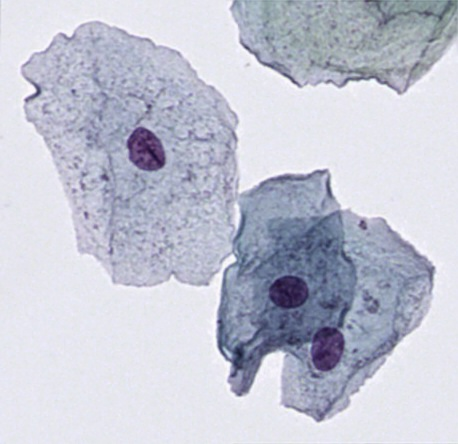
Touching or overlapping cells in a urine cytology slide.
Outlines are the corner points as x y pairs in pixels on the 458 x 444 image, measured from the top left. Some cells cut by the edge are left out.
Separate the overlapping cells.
Cells identified: 3 superficial squamous cells.
1. Superficial squamous epithelial cell: [58 34 49 48 33 54 21 68 21 76 36 88 25 98 23 112 44 137 53 156 72 210 77 249 81 254 97 258 111 280 121 286 155 286 171 278 193 286 209 284 233 249 237 233 235 202 239 193 239 167 235 157 237 117 223 96 200 81 184 57 172 48 157 45 143 36 133 36 103 22 86 22 71 34]
2. Superficial squamous epithelial cell: [328 170 316 170 309 174 290 172 274 176 245 191 239 198 241 224 233 240 236 259 223 274 221 299 217 308 217 346 231 365 229 388 238 396 249 392 258 368 266 356 274 352 303 350 318 334 339 326 352 306 357 278 345 252 347 220 334 198]
3. Superficial squamous epithelial cell: [384 218 363 218 355 212 344 211 314 218 281 219 273 224 269 244 252 271 263 289 255 316 255 345 264 356 273 352 284 353 281 368 281 404 289 410 303 412 317 422 327 421 351 404 354 393 379 372 397 344 421 324 431 308 435 266 398 235]